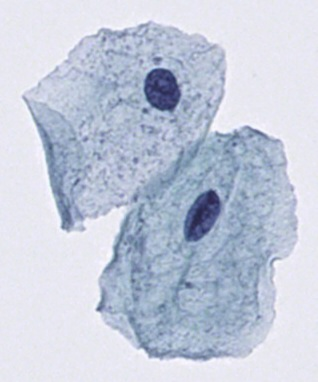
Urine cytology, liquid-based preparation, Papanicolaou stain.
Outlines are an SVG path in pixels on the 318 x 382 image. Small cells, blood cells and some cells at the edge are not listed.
- d="M219 45L212 44L200 35H188L153 21L131 29H102L80 40L59 67L51 71L38 86L26 92L23 99L43 143L51 191L61 215V226L66 232L76 233L82 229L87 219L100 217L119 207L150 201L190 170L201 153L213 119L225 97L227 67L225 53Z": superficial squamous cell
- d="M279 139L254 127H240L231 133L213 131L185 147L169 167L150 176L125 212L113 245V257L99 276L97 311L108 326L128 338L130 344L151 358L181 357L192 361H210L218 357H246L262 342L275 321L273 263L288 257L297 243V199L293 185L287 177V159Z": superficial squamous cell
In this view: 2 superficial squamous cells.